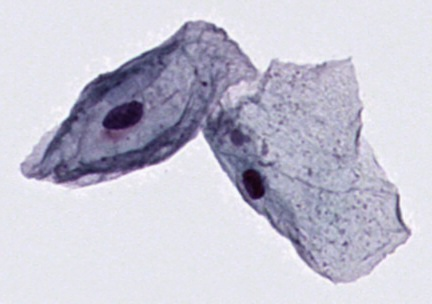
Papanicolaou-stained urine cytology from a healthy person.
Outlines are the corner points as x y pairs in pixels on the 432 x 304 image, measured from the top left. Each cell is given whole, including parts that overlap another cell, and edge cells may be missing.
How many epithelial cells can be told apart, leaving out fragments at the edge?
2 superficial squamous cells.
- [260 74 242 48 221 27 203 20 186 22 160 46 91 81 81 91 69 117 34 146 32 154 21 164 20 172 31 180 48 180 69 188 87 188 114 180 134 170 159 164 199 133 215 107 232 88 255 84 260 80]: superficial squamous epithelial cell
- [275 60 256 80 226 89 204 108 200 114 202 134 228 178 240 190 246 204 264 216 273 229 288 238 313 271 336 284 349 284 371 273 388 254 403 245 412 233 400 215 400 194 394 184 387 180 372 146 360 139 362 100 358 92 354 64 348 60 331 60 322 64 296 64]: superficial squamous epithelial cell